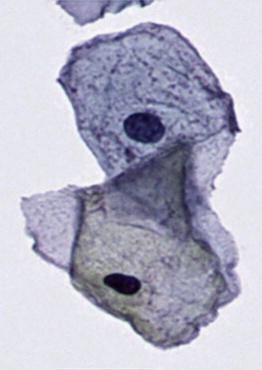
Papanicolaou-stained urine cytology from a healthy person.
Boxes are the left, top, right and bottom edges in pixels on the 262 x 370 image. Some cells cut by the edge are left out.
Superficial squamous cells: left=59, top=23, right=239, bottom=235; left=21, top=143, right=242, bottom=349
2 superficial squamous cells.